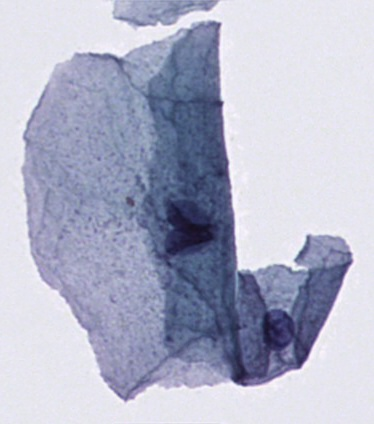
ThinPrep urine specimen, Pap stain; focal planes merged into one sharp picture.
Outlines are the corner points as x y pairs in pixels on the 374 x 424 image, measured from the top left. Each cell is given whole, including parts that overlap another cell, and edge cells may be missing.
1. Superficial squamous cell: [215 20 203 21 173 38 141 46 123 58 112 54 83 52 61 63 51 74 23 136 23 184 27 198 31 256 44 281 60 293 80 325 86 329 102 378 119 398 133 400 152 384 167 388 219 385 230 378 239 360 237 254 233 238 229 160 223 134 219 67 221 28]
2. Superficial squamous cell: [344 239 337 236 311 236 296 256 293 266 273 264 257 272 239 270 211 297 215 334 221 343 229 375 234 383 241 386 260 386 302 367 333 310 344 277 352 264 351 250]
Cells identified: 2 superficial squamous cells.